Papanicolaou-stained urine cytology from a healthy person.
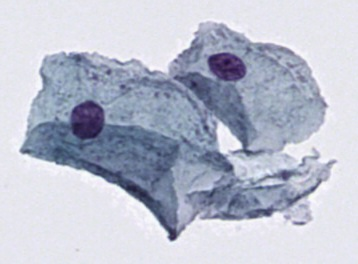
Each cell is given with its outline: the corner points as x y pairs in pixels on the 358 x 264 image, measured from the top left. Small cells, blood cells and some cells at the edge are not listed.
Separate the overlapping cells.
Cells identified: 2 superficial squamous cells.
1. Superficial squamous epithelial cell: [200 25 187 50 170 64 170 78 183 92 208 107 246 148 255 152 277 152 285 144 307 140 325 119 327 105 320 95 311 70 295 52 277 44 250 42 229 27 216 22]
2. Superficial squamous epithelial cell: [47 56 40 66 41 92 36 95 29 109 27 133 21 152 26 156 91 172 125 188 158 217 170 237 177 238 192 221 189 212 211 185 211 178 207 173 215 169 217 163 217 120 199 94 167 75 149 69 138 60 118 62 95 52 58 52]